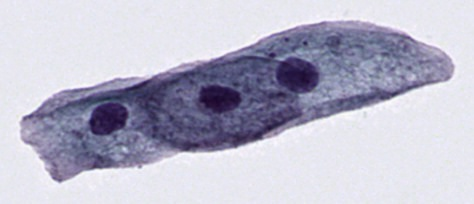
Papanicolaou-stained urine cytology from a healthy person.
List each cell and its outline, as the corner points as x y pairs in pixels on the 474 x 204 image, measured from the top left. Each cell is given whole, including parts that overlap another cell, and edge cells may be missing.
Superficial squamous cell at [455 65 450 55 438 47 419 44 402 31 364 21 322 20 310 25 290 27 202 64 161 86 149 96 148 105 153 113 156 134 171 144 190 148 240 147 282 136 321 117 384 104 403 94 448 82 455 74]
Superficial squamous cell at [302 77 294 66 285 61 248 56 177 73 165 80 146 85 136 92 133 129 147 134 157 144 179 152 224 151 259 143 273 128 291 122 301 115 302 110 297 99]
Superficial squamous cell at [168 81 139 75 116 77 86 88 60 90 37 110 21 118 22 141 34 147 56 184 66 183 76 175 86 172 146 169 180 154 181 149 161 114]
In this view: 3 superficial squamous cells.